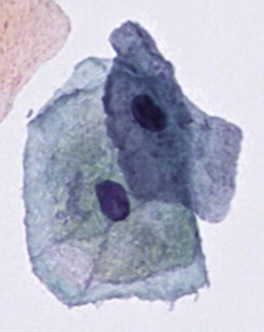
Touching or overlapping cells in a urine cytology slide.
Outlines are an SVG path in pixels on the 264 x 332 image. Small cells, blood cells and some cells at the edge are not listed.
- d="M125 22L110 36L116 57L110 64L102 90L106 134L115 147L124 181L133 193L144 200L176 204L190 210L202 221L218 224L230 211L236 187V165L242 131L236 125L198 110L178 86L173 66L162 57L145 29L136 22Z": superficial squamous epithelial cell
- d="M86 58L76 66L70 79L54 94L44 110L28 124L22 196L26 246L31 268L39 281L67 306L129 298L172 302L195 293L208 285V273L196 219L192 144L184 120L182 95L180 92L166 93L157 83L122 59L109 62L96 56Z": superficial squamous epithelial cell
Cells identified: 2 superficial squamous cells.